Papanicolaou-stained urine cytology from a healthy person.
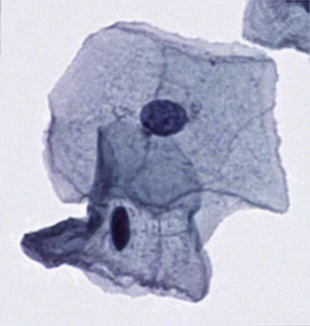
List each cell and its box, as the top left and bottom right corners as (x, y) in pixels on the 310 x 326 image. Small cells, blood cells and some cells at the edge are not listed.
- (43, 23), (290, 250): superficial squamous epithelial cell
- (21, 120), (213, 302): superficial squamous epithelial cell
Cells identified: 2 superficial squamous cells.